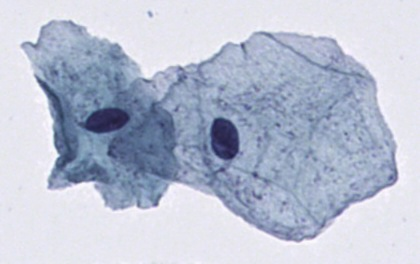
Touching or overlapping cells in a urine cytology slide.
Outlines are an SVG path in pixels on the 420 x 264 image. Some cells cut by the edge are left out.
- d="M51 21L42 28L38 40L22 44L32 63L34 78L48 97L54 120V144L58 159L48 178V187L51 190H62L79 182H92L110 209L122 210L132 206L145 210L153 209L176 176V132L172 117L159 104L152 82L142 77L135 61L122 48L110 40L92 36L86 28L69 20Z": superficial squamous cell
- d="M114 100L115 126L108 149L110 158L121 160L146 175L207 193L217 198L224 207L250 226L282 242L311 241L347 208L381 195L396 181V147L378 105L377 82L358 61L344 53L332 39L285 33L252 34L239 46L228 43L207 63L172 65L148 82L135 80L125 94Z": superficial squamous cell
Cells identified: 2 superficial squamous cells.